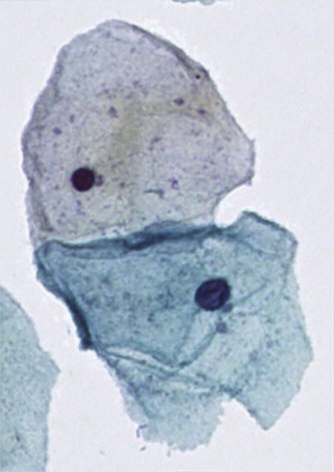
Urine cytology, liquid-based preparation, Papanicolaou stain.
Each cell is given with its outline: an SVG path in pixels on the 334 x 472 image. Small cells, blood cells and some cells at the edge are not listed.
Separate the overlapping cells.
In this view: 2 superficial squamous cells.
- d="M166 39L122 20H108L97 28L76 36L57 54L55 68L33 106L31 119L21 138L23 172L29 180L25 212L31 242L35 247L33 258L38 270H55L67 262L78 260H113L145 250L189 252L204 243L217 230L213 218L222 199L233 188L249 184L255 176L253 142L230 114L211 77L203 66Z": superficial squamous epithelial cell
- d="M274 221L255 212H244L234 223L222 228L215 224L198 226L186 222H165L123 238L98 240L79 246L52 242L36 250L37 278L45 288L65 303L71 312L79 334V346L102 359L118 384L126 412L136 424L139 436L145 441L163 442L176 450H192L203 446L213 436L220 421L223 403L226 400H237L255 422L267 430L276 423L299 392L304 370L313 358V346L308 338L299 302V284L293 267L297 256V240L292 233Z": superficial squamous epithelial cell